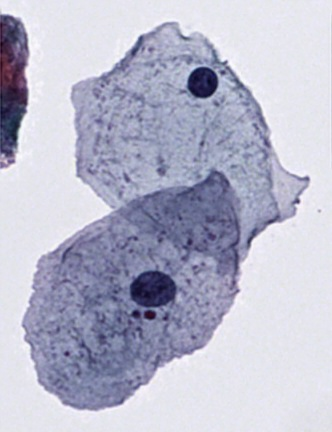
Urine cytology, liquid-based preparation, Papanicolaou stain.
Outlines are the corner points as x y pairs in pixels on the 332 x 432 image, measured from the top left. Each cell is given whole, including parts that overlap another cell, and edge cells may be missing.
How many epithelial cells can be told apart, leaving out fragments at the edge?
2 superficial squamous cells.
- [166 22 139 37 127 55 110 71 98 78 87 78 73 87 77 176 105 203 144 232 161 232 186 250 240 264 248 254 253 238 264 228 288 220 296 214 298 200 310 179 307 176 292 174 283 168 270 142 270 131 262 109 210 40 200 32 185 34 176 23]: superficial squamous cell
- [222 176 211 176 194 186 168 188 136 198 106 217 90 223 63 241 56 250 41 257 34 272 32 297 22 320 22 328 32 352 36 378 44 390 71 408 107 410 129 399 152 379 157 369 174 358 192 354 210 341 236 299 240 281 240 262 248 250 240 230 232 186]: superficial squamous cell